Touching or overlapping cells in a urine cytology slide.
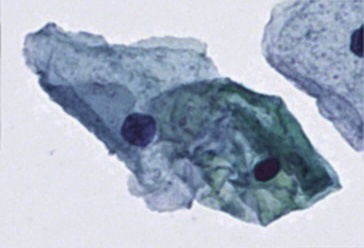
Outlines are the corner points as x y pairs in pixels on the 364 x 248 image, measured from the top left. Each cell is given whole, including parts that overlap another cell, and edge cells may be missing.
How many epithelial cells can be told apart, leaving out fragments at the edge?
In this view: 2 superficial squamous cells.
1. Superficial squamous epithelial cell: [26 37 26 65 37 75 40 86 56 104 87 127 129 166 132 172 128 180 130 194 144 200 156 212 174 212 190 208 206 180 201 150 215 139 224 120 226 80 218 77 205 43 198 38 150 36 134 44 108 44 104 38 94 34 72 34 64 32 54 24 47 24]
2. Superficial squamous epithelial cell: [152 106 158 136 169 168 179 181 190 188 194 200 202 206 230 214 242 222 270 226 291 212 309 208 322 198 338 192 342 187 335 170 314 150 299 121 290 114 284 101 278 96 248 90 233 80 218 78 185 84 164 94]